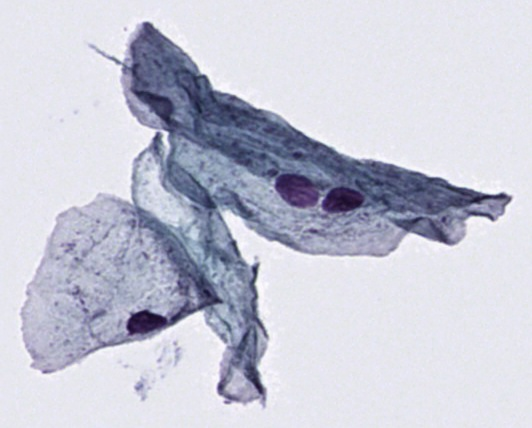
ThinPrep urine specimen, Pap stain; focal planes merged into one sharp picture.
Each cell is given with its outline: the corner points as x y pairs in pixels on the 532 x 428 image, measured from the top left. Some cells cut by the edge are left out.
Superficial squamous cell at [137 22 126 37 121 52 121 85 126 110 133 120 182 142 211 147 208 145 209 82 201 64 186 54 151 18]
Superficial squamous cell at [158 174 166 189 188 198 198 206 233 212 259 235 300 253 318 256 386 256 408 234 426 236 446 244 458 244 466 233 466 221 476 216 496 220 502 216 510 201 506 194 483 194 453 186 445 180 430 178 426 174 404 170 396 165 340 154 298 131 271 111 255 108 238 97 214 91 203 76 197 77 192 85 186 120 182 127 170 134 168 150]
Superficial squamous cell at [155 135 138 152 134 161 131 179 133 208 163 244 178 278 192 288 205 328 232 354 248 362 262 329 256 290 258 264 244 254 229 220 198 177 179 163 166 138]
Superficial squamous cell at [222 293 196 260 188 242 168 222 151 210 136 207 122 198 102 192 90 204 80 208 68 208 59 214 48 238 42 262 26 291 26 302 20 314 22 340 37 371 57 372 98 348 152 339 186 316 200 310 205 312 222 299]
Cells identified: 4 superficial squamous cells.